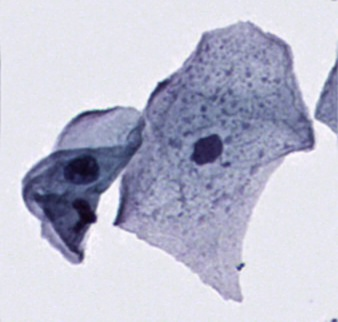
Urine cytology, liquid-based preparation, Papanicolaou stain.
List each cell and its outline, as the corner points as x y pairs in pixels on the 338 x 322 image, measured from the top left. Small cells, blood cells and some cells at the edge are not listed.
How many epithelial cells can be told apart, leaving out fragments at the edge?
In this view: 3 superficial squamous cells.
- [249 21 237 21 233 25 207 31 183 67 156 86 143 111 143 127 121 175 121 202 115 219 117 228 129 231 149 245 167 252 195 271 218 294 234 303 239 303 243 297 239 281 243 262 243 238 253 207 263 187 289 154 295 151 311 151 315 146 309 111 293 71 292 49 277 36 262 31]: superficial squamous cell
- [138 108 105 107 80 116 67 126 49 169 51 175 39 238 50 251 69 265 79 265 85 233 99 200 116 176 133 159 147 131 147 117]: superficial squamous cell
- [138 138 134 137 120 147 110 149 59 149 37 161 23 177 21 196 25 207 41 221 43 239 57 248 69 263 79 265 84 258 85 239 97 219 99 198 112 185 136 149]: superficial squamous cell